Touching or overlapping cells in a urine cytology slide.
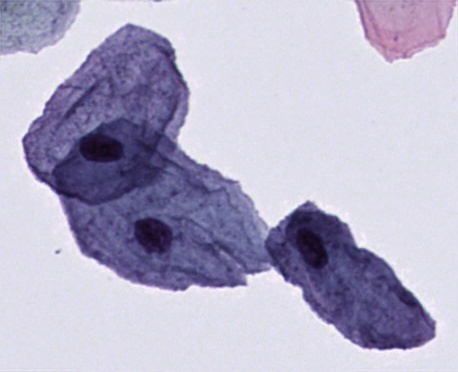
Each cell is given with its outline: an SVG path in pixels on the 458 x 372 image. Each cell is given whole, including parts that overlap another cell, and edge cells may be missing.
1. Superficial squamous cell: d="M162 36L134 24H125L98 45L79 69L55 90L44 112L32 122L23 138L25 162L38 180L51 186L60 196H75L100 204L131 190L148 186L161 176L178 153L177 138L189 112L187 83L177 68L173 46Z"
2. Superficial squamous cell: d="M55 174L53 188L61 198V206L71 234L81 253L131 283L182 292L191 286L237 288L246 284L250 274L261 273L272 267L273 231L268 229L253 200L245 194L240 184L219 171L193 161L177 145L149 128L127 120L109 122L94 131L82 147L61 164Z"
3. Superficial squamous cell: d="M269 232L267 251L278 273L300 289L305 302L320 319L339 330L353 344L372 350H411L434 338L437 325L422 303L398 281L392 267L371 251L359 248L347 224L335 215L319 209L315 202L302 203Z"
3 superficial squamous cells.